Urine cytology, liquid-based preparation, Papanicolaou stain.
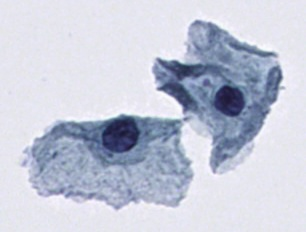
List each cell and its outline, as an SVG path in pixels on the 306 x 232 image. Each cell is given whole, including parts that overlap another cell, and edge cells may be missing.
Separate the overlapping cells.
In this view: 2 superficial squamous cells.
- d="M197 20L191 23L187 32L184 60L175 62L158 58L153 62V78L159 90L181 104L189 126L210 139V171L213 174H226L251 154L253 141L281 90L283 70L275 53L259 50L239 41L213 23Z": superficial squamous cell
- d="M183 124L175 118L121 114L105 120L53 124L48 133L37 138L25 152L30 184L41 196L60 194L75 202L100 200L115 208H123L132 202L179 206L193 180V164L183 146Z": superficial squamous cell